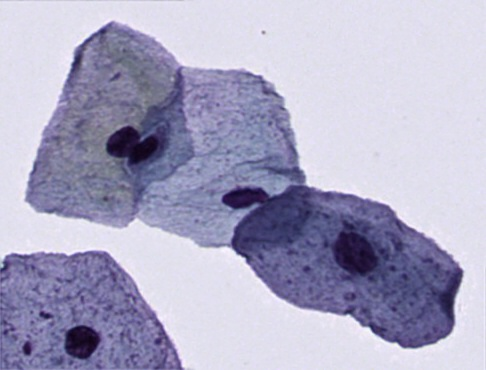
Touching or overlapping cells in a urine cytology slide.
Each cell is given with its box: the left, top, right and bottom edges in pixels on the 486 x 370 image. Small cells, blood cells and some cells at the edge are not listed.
Superficial squamous cells: left=25, top=21, right=194, bottom=227; left=129, top=67, right=309, bottom=255; left=231, top=185, right=463, bottom=349; left=1, top=251, right=181, bottom=369
In this view: 4 superficial squamous cells.